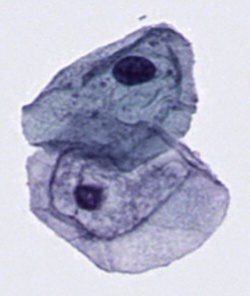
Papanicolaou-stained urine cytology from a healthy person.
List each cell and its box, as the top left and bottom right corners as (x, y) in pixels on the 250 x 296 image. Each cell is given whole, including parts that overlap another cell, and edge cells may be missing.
Superficial squamous epithelial cell at (21, 24), (199, 172)
Superficial squamous epithelial cell at (27, 112), (231, 274)
2 superficial squamous cells.